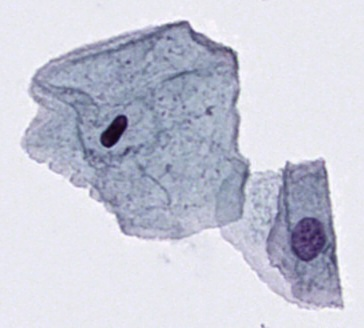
Urine cytology, liquid-based preparation, Papanicolaou stain.
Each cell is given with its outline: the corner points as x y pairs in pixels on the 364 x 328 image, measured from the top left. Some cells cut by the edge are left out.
1. Superficial squamous cell: [188 20 148 26 100 42 78 46 42 66 30 82 28 90 38 106 38 112 22 136 20 144 26 154 36 162 46 164 52 172 66 177 73 185 86 187 91 197 115 216 122 232 145 240 183 240 202 230 225 226 240 218 246 204 246 182 250 175 250 162 238 148 238 56 230 47 197 33]
2. Superficial squamous cell: [252 174 224 202 220 217 222 238 239 249 255 273 286 301 310 310 341 307 344 302 328 170 324 160 316 158 306 162 290 162 280 172]
In this view: 2 superficial squamous cells.